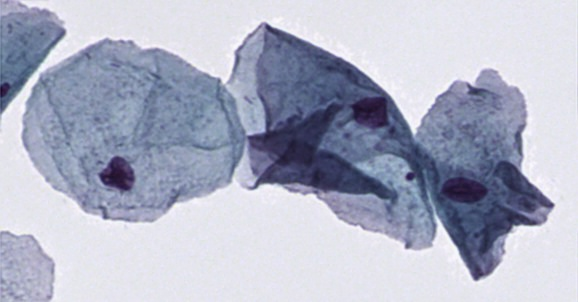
Urine cytology, liquid-based preparation, Papanicolaou stain.
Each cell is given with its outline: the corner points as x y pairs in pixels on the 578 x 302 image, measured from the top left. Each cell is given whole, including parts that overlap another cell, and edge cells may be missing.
- [33 87 23 115 21 141 37 171 49 184 77 201 84 212 116 221 151 223 166 214 179 201 207 196 221 187 227 187 243 159 245 131 233 97 228 94 223 83 159 47 139 49 133 41 126 39 103 39 44 72]: superficial squamous epithelial cell
- [257 25 240 49 234 73 227 85 224 86 218 80 216 87 219 106 224 112 231 134 238 187 252 190 275 185 292 195 315 194 344 221 364 225 389 236 412 251 422 251 428 244 431 248 438 233 440 217 439 182 434 160 389 93 366 72 337 53 305 39 274 30 264 22]: superficial squamous epithelial cell
- [493 69 483 70 474 83 453 82 436 98 417 127 415 141 409 153 411 163 425 185 440 223 459 250 472 277 479 281 491 275 502 261 507 235 517 227 542 225 553 210 553 201 526 180 520 171 523 160 523 133 527 126 525 99 518 89 504 82]: superficial squamous epithelial cell
Cells identified: 3 superficial squamous cells.